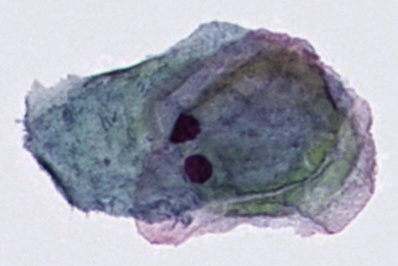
Touching or overlapping cells in a urine cytology slide.
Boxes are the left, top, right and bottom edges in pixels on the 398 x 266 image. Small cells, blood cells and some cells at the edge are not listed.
Superficial squamous cells: left=23, top=21, right=355, bottom=227; left=134, top=32, right=379, bottom=244
In this view: 2 superficial squamous cells.